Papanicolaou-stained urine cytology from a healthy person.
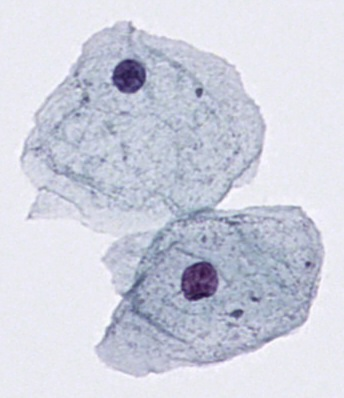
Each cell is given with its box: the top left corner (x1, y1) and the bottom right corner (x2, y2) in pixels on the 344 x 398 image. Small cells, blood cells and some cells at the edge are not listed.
Superficial squamous epithelial cell at x1=20, y1=21, x2=266, y2=235
Superficial squamous epithelial cell at x1=96, y1=205, x2=326, y2=379
2 superficial squamous cells.